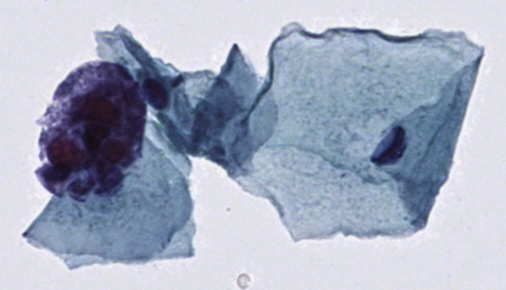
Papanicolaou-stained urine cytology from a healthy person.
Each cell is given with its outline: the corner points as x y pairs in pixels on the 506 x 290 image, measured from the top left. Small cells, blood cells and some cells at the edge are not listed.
Superficial squamous cell at [98 32 97 43 105 72 116 82 133 83 143 103 161 123 170 144 176 149 183 149 186 134 181 121 186 116 192 117 181 91 180 74 168 63 150 56 122 26]
Superficial squamous cell at [116 63 83 63 57 87 54 104 48 113 53 124 42 133 39 146 48 164 64 176 69 177 99 162 124 169 139 151 147 120 148 99 133 75]
Superficial squamous cell at [287 23 269 48 267 78 260 81 240 114 222 130 216 151 217 161 237 185 252 195 271 202 289 235 297 241 329 239 337 235 363 239 402 239 413 235 425 226 435 197 450 175 457 139 485 51 467 35 457 31 427 29 419 35 408 36 390 35 377 29 332 27 313 33 297 21]
Urothelial cell at [105 139 90 142 64 125 49 127 41 133 39 141 47 163 41 169 49 170 54 180 60 183 89 166 104 150]
Superficial squamous cell at [193 161 174 148 160 122 152 121 144 127 138 141 132 145 105 141 98 146 88 147 85 162 81 167 39 167 35 174 53 197 35 223 26 230 25 238 35 247 54 252 73 269 86 265 139 265 160 259 188 259 195 253 195 221 189 189]
In this view: 4 superficial squamous cells and 1 urothelial cell.